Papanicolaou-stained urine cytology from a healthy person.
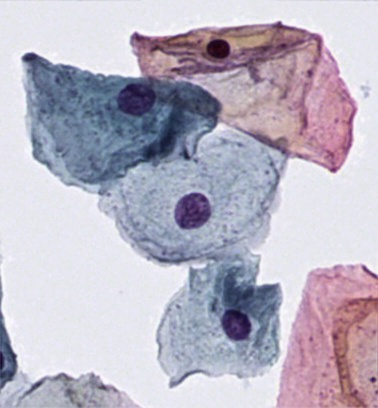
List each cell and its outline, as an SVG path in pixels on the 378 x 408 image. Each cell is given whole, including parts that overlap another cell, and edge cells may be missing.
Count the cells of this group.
Cells identified: 4 superficial squamous cells.
1. Superficial squamous epithelial cell: d="M134 31L130 44L140 68L142 88L151 97L174 108L241 131L291 159L306 160L324 167L330 174L337 173L354 142L353 117L358 104L341 77L337 61L324 46L320 34L281 24L234 29L200 27L178 34L155 36Z"
2. Superficial squamous epithelial cell: d="M21 55L26 94V126L34 159L44 163L63 183L73 184L91 194L105 195L113 191L119 184L120 177L140 161L162 164L167 160L192 158L201 136L212 130L217 123L221 103L194 85L171 82L160 77L141 78L118 73L106 77L75 64L51 61L35 53L23 52Z"
3. Superficial squamous epithelial cell: d="M285 140L273 141L264 134L249 133L233 126L224 127L188 111H176L170 115L157 140L137 152L118 151L109 157L104 178L98 184L99 209L117 225L124 242L133 246L138 255L161 268L224 263L240 258L263 245L270 233L271 216L282 207L280 183L289 168Z"
4. Superficial squamous epithelial cell: d="M256 253L235 250L214 258L209 264L195 266L186 285L169 300L157 328L159 364L172 386H177L191 374H203L211 378L227 374L238 378H255L269 372L280 357L283 290L277 284L261 286L258 284L257 275L261 264Z"